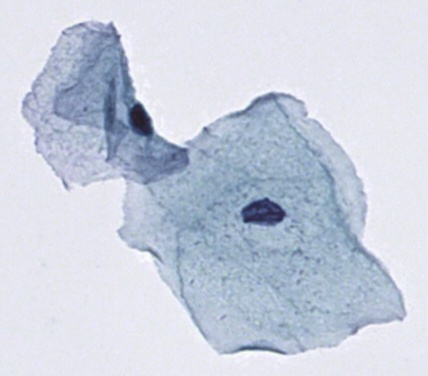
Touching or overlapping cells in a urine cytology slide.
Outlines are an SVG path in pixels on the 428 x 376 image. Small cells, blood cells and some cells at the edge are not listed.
- d="M64 29L53 46L43 71L33 82L22 103V115L33 126L34 144L38 154L68 188H81L118 176L128 182L148 184L182 170L186 164L185 150L155 134L150 114L136 99L128 60L116 27L108 22L88 20Z": superficial squamous epithelial cell
- d="M282 92H268L258 96L240 112L226 114L202 129L197 137L184 146L169 144L158 136H145L142 140L146 144V150L126 179L128 184L122 202L124 221L119 228L120 238L129 247L151 255L160 278L188 310L190 318L214 350L222 354H235L245 350L299 354L316 348H331L368 324L398 322L406 316L402 294L379 259L360 242L368 210L362 180L341 147L317 121L311 119L304 102Z": superficial squamous epithelial cell
In this view: 2 superficial squamous cells.